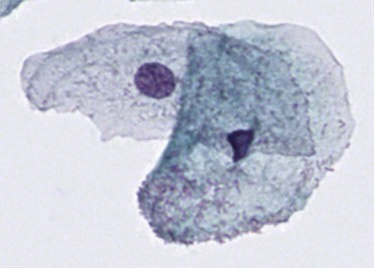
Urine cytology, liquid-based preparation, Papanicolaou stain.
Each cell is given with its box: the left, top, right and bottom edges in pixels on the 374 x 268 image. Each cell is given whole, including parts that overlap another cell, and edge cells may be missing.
Superficial squamous cells: left=21, top=22, right=279, bottom=152; left=137, top=22, right=355, bottom=244
2 superficial squamous cells.